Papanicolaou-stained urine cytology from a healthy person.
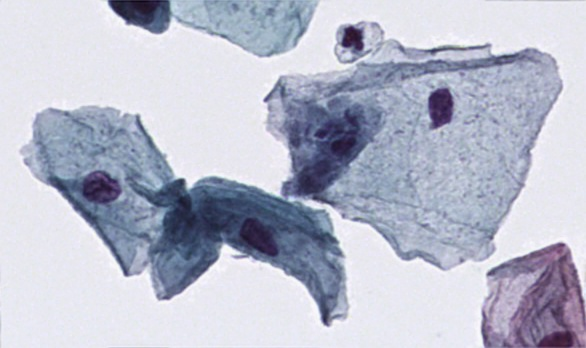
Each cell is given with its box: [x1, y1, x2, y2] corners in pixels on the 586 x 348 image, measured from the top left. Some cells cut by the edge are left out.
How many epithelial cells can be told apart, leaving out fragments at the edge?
Cells identified: 4 superficial squamous cells.
Superficial squamous epithelial cell at [265, 40, 563, 270]
Superficial squamous epithelial cell at [21, 106, 195, 276]
Superficial squamous epithelial cell at [165, 176, 349, 326]
Superficial squamous epithelial cell at [149, 190, 224, 300]